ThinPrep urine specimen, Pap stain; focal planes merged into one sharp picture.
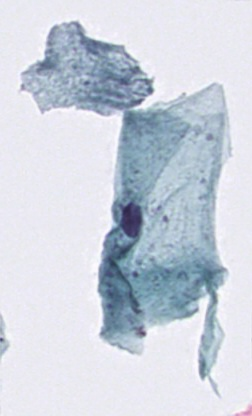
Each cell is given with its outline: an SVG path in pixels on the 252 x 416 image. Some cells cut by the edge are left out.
1. Superficial squamous epithelial cell: d="M20 79L21 87L34 96L40 110L80 108L104 116H113L135 108L148 100L154 92L150 76L125 49L89 38L79 22L58 24L50 30L43 61L29 67Z"
2. Superficial squamous epithelial cell: d="M219 84H212L194 94H182L171 102L156 104L144 110H132L125 113L122 118L114 170V228L106 234L102 245L98 294L104 316L101 339L132 354H140L143 350L144 336L148 326L186 318L197 310L200 298L213 297L228 279V270L222 266L216 248V188L220 172L230 158V126L224 92Z"
Cells identified: 2 superficial squamous cells.